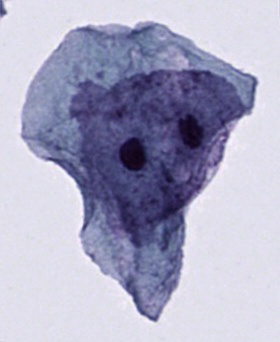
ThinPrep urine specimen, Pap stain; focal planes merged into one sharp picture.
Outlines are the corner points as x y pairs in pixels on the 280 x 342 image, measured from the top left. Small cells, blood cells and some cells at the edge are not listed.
- [224 74 210 70 160 70 131 78 115 79 105 84 82 77 74 83 69 97 69 110 82 136 85 156 97 176 110 188 122 225 133 242 146 238 197 196 208 170 225 154 245 113 246 105 239 88]: superficial squamous epithelial cell
- [104 20 71 31 58 42 28 100 22 118 22 133 36 157 66 170 78 182 86 202 82 240 84 251 90 260 127 290 148 323 156 322 158 325 159 320 168 313 183 285 192 206 219 173 234 132 256 105 260 92 259 80 237 68 225 57 212 52 202 42 183 36 162 20 153 23 125 19]: superficial squamous epithelial cell
In this view: 2 superficial squamous cells.